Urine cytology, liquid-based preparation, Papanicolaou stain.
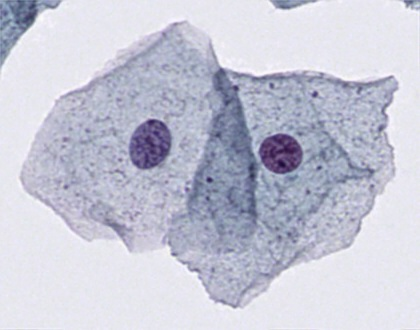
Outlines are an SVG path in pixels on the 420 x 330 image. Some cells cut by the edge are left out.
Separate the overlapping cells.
Cells identified: 2 superficial squamous cells.
1. Superficial squamous cell: d="M174 21L158 33L138 39L120 51L88 85L68 92L58 99L36 133L31 151L20 172V179L26 191L48 205L65 220L73 232L87 241L121 239L132 253H144L166 245L173 251H190L205 257L240 248L254 232L258 164L244 119V107L226 71L219 66L211 41L206 34L188 22Z"
2. Superficial squamous cell: d="M396 78L344 81L317 71H290L270 75H249L226 69L217 72L212 89L210 139L190 183L186 205L171 221L166 232V245L172 255L202 279L212 300L229 307H246L265 292L277 276L289 268L342 251L354 242L378 193L385 188L396 171L394 151L386 134V109L398 87Z"